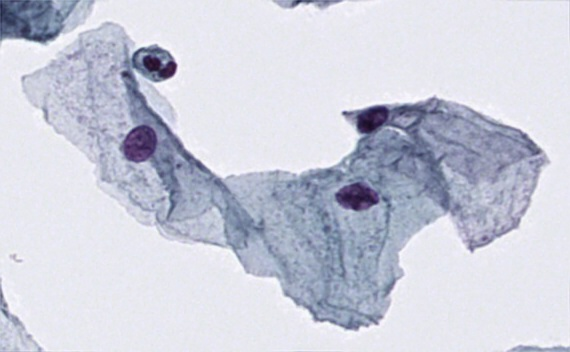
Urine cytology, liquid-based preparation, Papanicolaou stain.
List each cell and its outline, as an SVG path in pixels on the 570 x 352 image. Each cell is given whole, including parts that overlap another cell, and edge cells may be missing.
Superficial squamous epithelial cell at d="M22 76L30 102L52 126L69 136L93 166V179L98 189L115 200L136 222L146 226L154 225L163 238L172 242L201 243L223 248L248 246V231L254 221L252 215L223 182L198 162L185 146L175 126L176 114L172 103L145 76L136 57L133 39L117 22L105 20L89 32H80L68 48L57 52L42 66Z"
Superficial squamous epithelial cell at d="M342 113L357 129L356 150L376 165L422 182L429 195L453 215L455 225L469 250L496 244L518 225L531 197L534 181L548 164V157L541 145L518 128L449 99L430 96L404 104L379 105Z"
Superficial squamous epithelial cell at d="M394 130H381L362 136L350 155L330 168H313L301 174L285 170L237 174L223 180L217 188L215 202L221 214L225 238L238 256L241 266L255 276L279 279L284 295L305 308L315 321L335 324L347 330H361L381 321L391 306V290L403 274L399 266L401 248L422 227L445 216L451 208L447 178L434 155L409 137Z"
3 superficial squamous cells.